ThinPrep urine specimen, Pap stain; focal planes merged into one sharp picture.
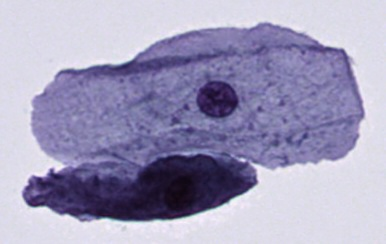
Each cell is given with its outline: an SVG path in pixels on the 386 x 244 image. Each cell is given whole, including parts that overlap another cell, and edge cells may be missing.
- d="M365 110L352 62L345 51L324 46L307 34L264 23L247 30L207 28L186 32L156 42L125 64H103L81 70H62L32 101L31 130L44 153L68 166L103 164L119 160L142 168L166 156L213 154L243 158L267 168H286L295 164L339 160L345 156L359 136V124Z": superficial squamous epithelial cell
- d="M257 173L253 166L233 156L196 152L190 156H163L144 168L133 166L124 160H107L69 166L49 176H33L26 182L23 198L29 206H49L53 212L75 216L87 222L175 220L219 208L239 194L251 190L257 182Z": superficial squamous epithelial cell
2 superficial squamous cells.